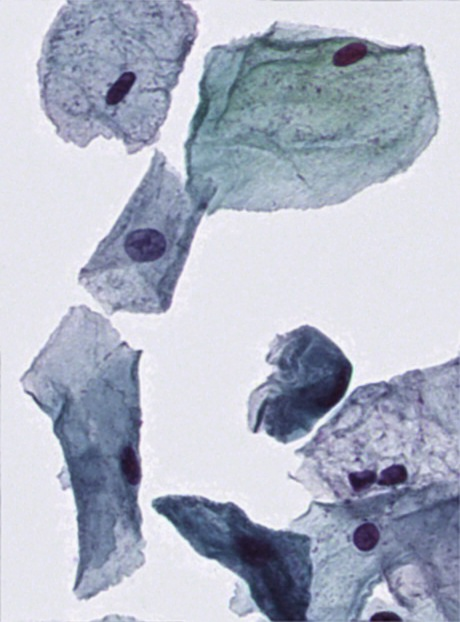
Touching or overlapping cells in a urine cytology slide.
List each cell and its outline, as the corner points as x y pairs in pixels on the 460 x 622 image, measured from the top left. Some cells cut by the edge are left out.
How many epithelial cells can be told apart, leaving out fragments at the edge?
In this view: 7 superficial squamous cells.
- [188 3 70 3 59 10 44 37 36 70 40 82 40 105 64 141 85 147 98 137 118 139 123 142 128 153 140 153 158 141 172 100 170 95 180 81 184 64 198 35 198 13]: superficial squamous cell
- [423 48 417 43 372 43 358 37 332 35 313 25 278 21 263 35 240 37 209 50 204 57 204 72 198 85 199 105 188 127 188 138 184 145 186 191 195 206 203 213 268 213 278 209 319 209 344 203 364 188 406 171 431 142 440 124 440 109]: superficial squamous cell
- [160 151 154 152 149 170 127 201 117 223 102 239 78 275 80 285 106 313 165 312 173 299 208 201 209 190 183 181]: superficial squamous cell
- [310 325 279 335 269 345 266 357 273 367 272 374 248 397 246 421 251 432 266 433 282 443 302 439 348 391 352 380 350 361 325 334]: superficial squamous cell
- [76 305 68 311 51 334 38 357 20 379 20 385 36 405 52 417 54 433 62 443 66 466 59 473 58 482 65 489 73 491 76 503 78 565 74 594 78 599 86 600 118 584 142 567 146 561 142 513 138 504 138 490 142 479 142 405 138 376 140 351 124 343 107 318 86 305]: superficial squamous cell
- [459 359 428 369 402 373 387 382 378 381 356 388 322 421 301 447 300 465 294 469 292 477 310 493 316 503 346 509 356 520 382 524 397 515 436 507 458 499]: superficial squamous cell
- [156 500 154 509 170 519 195 550 219 561 244 579 250 588 249 602 252 608 259 608 272 621 302 621 309 617 314 572 310 537 294 530 274 531 253 522 240 506 234 503 217 503 204 497 165 495]: superficial squamous cell